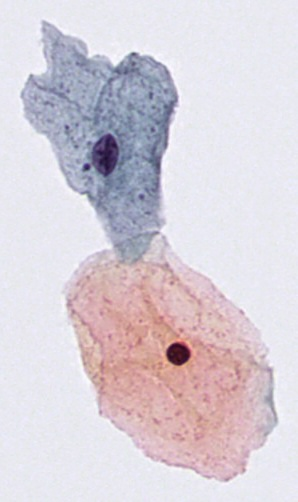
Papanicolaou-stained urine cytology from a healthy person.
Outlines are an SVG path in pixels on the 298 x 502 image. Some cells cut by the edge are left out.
1. Superficial squamous cell: d="M45 21L41 26L47 71L30 77L25 83L21 94L23 113L33 129L51 142L65 181L92 205L123 263H135L147 252L165 223L161 192V159L167 148L169 128L177 108L175 83L171 79V73L152 57L130 53L114 66L103 56L91 55L83 42L67 36L53 23Z"
2. Superficial squamous cell: d="M89 256L69 277L63 294L67 317L75 329L83 367L95 389L97 408L102 416L128 435L141 453L157 463L195 471L205 478L231 481L240 476L249 463L251 452L267 440L279 419L273 402L274 374L267 348L255 325L208 278L178 259L161 233L138 235L113 249L101 250Z"
Cells identified: 2 superficial squamous cells.